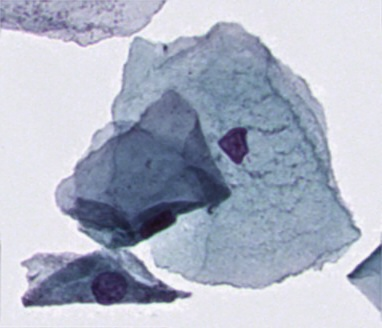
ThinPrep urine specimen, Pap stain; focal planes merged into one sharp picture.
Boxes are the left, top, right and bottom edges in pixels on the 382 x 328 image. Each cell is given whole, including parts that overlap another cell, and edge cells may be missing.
- left=91, top=22, right=361, bottom=288: superficial squamous cell
- left=55, top=124, right=227, bottom=248: superficial squamous cell
- left=21, top=250, right=191, bottom=306: superficial squamous cell
3 superficial squamous cells.